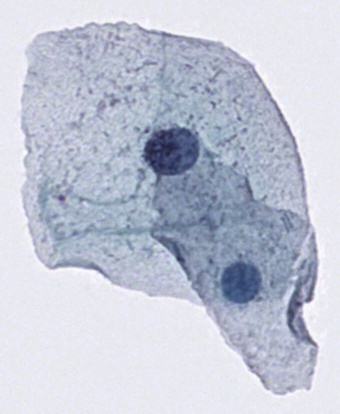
Touching or overlapping cells in a urine cytology slide.
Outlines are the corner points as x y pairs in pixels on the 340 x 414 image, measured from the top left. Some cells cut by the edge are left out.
1. Superficial squamous epithelial cell: [37 39 27 54 28 93 20 111 29 152 25 162 28 179 21 187 29 230 36 250 50 270 76 268 101 273 113 286 134 291 140 297 164 298 189 303 196 308 223 303 273 303 287 297 292 268 308 237 310 201 302 159 288 122 279 110 275 97 255 75 252 64 224 44 191 40 168 33 152 33 135 23 126 26 108 24 94 30 74 27 59 33 51 32]
2. Superficial squamous epithelial cell: [192 124 172 139 161 160 153 207 160 216 151 229 151 234 187 271 204 307 214 318 217 330 243 358 251 375 262 381 270 393 278 396 291 395 314 384 319 358 318 343 308 329 305 317 305 305 313 304 317 297 320 277 320 256 312 234 313 226 298 212 273 208 266 198 261 201 255 200 250 184 214 158 205 139]
2 superficial squamous cells.